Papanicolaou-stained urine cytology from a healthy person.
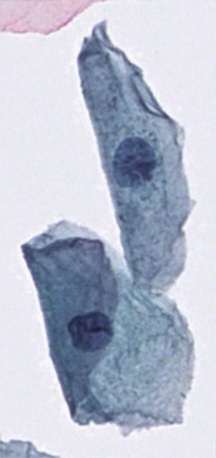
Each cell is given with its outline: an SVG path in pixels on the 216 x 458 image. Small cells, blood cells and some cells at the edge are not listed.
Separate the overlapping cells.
2 superficial squamous cells.
1. Superficial squamous epithelial cell: d="M101 21L93 28L78 56L82 94L97 137L100 161L112 196L128 270L144 290L151 293H166L184 271L188 250L184 223L194 208L182 165L184 130L160 109L140 69L110 42L108 25Z"
2. Superficial squamous epithelial cell: d="M23 244L22 255L28 263L40 297V307L48 333L50 358L58 374L64 399L68 403L70 417L80 425L112 423L123 435L160 425L180 424L184 419L185 397L194 379L196 349L188 323L175 302L166 294L149 288L128 274L116 253L102 239L78 224L58 221Z"